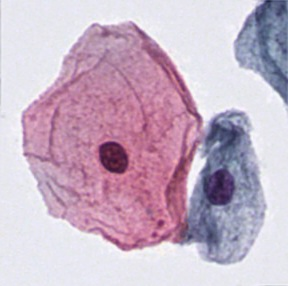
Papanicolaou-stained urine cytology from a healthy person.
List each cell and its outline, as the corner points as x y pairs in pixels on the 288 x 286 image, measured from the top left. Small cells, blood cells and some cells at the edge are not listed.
1. Superficial squamous epithelial cell: [94 23 85 30 64 57 56 81 25 108 20 119 22 153 38 181 48 213 52 217 62 219 78 230 100 235 124 251 137 251 162 243 187 243 190 240 188 175 204 137 202 113 172 60 137 24 130 21 114 25]
2. Superficial squamous epithelial cell: [237 109 221 112 204 127 200 141 204 161 192 191 186 220 186 237 195 244 198 255 217 265 235 265 243 260 253 247 266 221 266 199 260 183 260 166 250 138 252 123 246 114]
In this view: 2 superficial squamous cells.